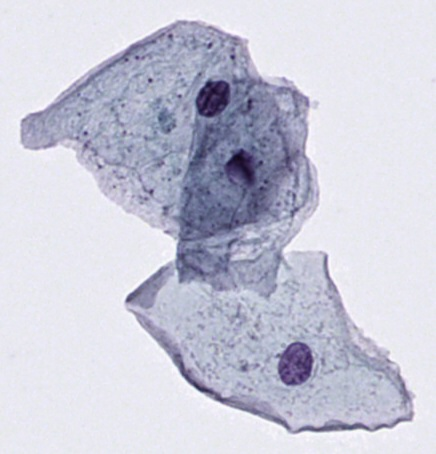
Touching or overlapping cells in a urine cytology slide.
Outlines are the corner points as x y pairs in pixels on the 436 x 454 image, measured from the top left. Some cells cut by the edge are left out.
- [20 125 20 141 25 148 34 151 57 145 70 148 76 154 76 159 94 175 104 195 118 203 124 211 184 241 221 241 242 231 261 231 287 219 300 223 311 215 318 203 316 174 304 151 308 111 305 97 290 83 279 91 270 81 264 81 252 63 246 39 200 21 176 21 118 52 74 81 49 107 26 116]: superficial squamous cell
- [284 79 262 81 232 103 204 113 198 121 178 211 180 243 176 263 181 277 186 281 206 283 217 289 251 289 261 293 272 291 284 247 318 207 316 171 304 151 308 135 308 102]: superficial squamous cell
- [124 301 126 309 170 355 180 375 192 387 216 402 278 423 292 433 383 431 414 418 414 396 404 383 400 368 386 351 358 329 347 313 330 277 325 252 282 253 275 249 263 249 251 253 229 254 205 245 190 243 180 248 172 264 162 266 151 274]: superficial squamous cell
Cells identified: 3 superficial squamous cells.